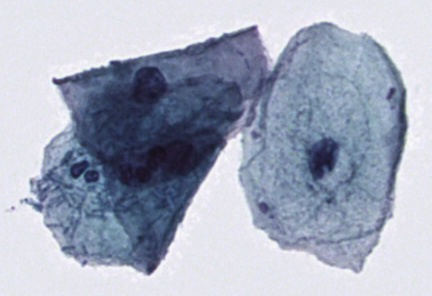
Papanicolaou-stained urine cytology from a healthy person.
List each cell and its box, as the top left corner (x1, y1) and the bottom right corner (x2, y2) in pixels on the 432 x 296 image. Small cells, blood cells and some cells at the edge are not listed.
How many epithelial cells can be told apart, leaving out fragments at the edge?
Cells identified: 3 superficial squamous cells.
1. Superficial squamous epithelial cell: x1=54, y1=26, x2=274, y2=190
2. Superficial squamous epithelial cell: x1=238, y1=22, x2=408, y2=272
3. Superficial squamous epithelial cell: x1=32, y1=88, x2=228, y2=276